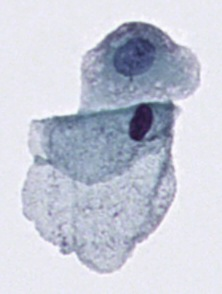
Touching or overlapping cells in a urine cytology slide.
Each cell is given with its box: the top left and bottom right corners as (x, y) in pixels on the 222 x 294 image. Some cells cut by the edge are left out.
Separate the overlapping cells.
In this view: 2 superficial squamous cells.
Superficial squamous cells: (80, 21), (201, 140); (21, 101), (179, 273)